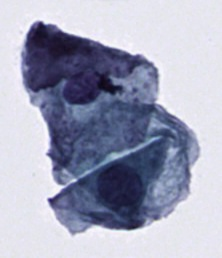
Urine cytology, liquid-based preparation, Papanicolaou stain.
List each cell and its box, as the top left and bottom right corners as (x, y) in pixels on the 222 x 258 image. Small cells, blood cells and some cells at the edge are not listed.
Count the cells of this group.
2 superficial squamous cells.
Superficial squamous cells: (21, 21), (159, 185); (49, 103), (201, 235)